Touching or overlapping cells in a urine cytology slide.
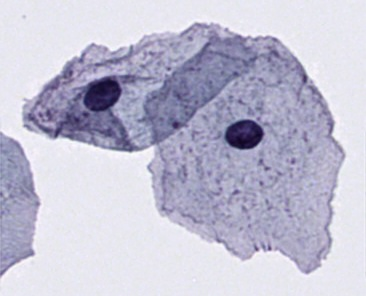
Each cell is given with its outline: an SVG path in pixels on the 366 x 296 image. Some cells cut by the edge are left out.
- d="M248 38H242L215 24H195L180 34H152L132 47L110 51L100 44L86 47L80 56L68 61L60 74L49 80L41 92L25 104L23 124L28 130L47 138H65L106 150L141 152L177 132L203 104L243 72L253 56Z": superficial squamous epithelial cell
- d="M220 33L193 60L172 73L149 101V122L155 141L149 171L153 176L155 206L164 218L208 242L221 243L240 260H247L261 250H277L294 261L301 271L309 274L321 266L333 243L330 232L333 198L337 189V174L345 158L343 147L331 136L335 118L317 86L306 76L299 60L273 36L243 38L231 32Z": superficial squamous epithelial cell
Cells identified: 2 superficial squamous cells.